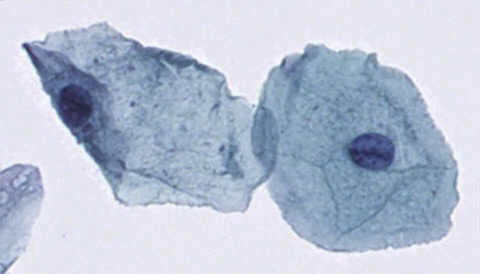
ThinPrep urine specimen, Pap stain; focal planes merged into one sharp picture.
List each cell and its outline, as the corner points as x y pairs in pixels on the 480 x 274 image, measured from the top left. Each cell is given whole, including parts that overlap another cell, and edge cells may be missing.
Superficial squamous epithelial cell at [24 43 24 49 32 59 43 90 50 97 55 111 70 133 97 162 122 205 184 205 208 207 221 213 242 213 248 209 253 192 269 179 278 156 280 125 268 110 259 107 254 109 248 100 234 95 226 77 214 68 188 55 158 47 145 47 123 36 106 23 94 23 82 29 56 31 43 41]
Superficial squamous epithelial cell at [283 58 270 71 260 91 252 127 252 149 268 172 268 193 279 206 289 226 302 239 325 251 335 253 379 251 387 247 410 247 442 239 452 225 450 215 458 201 458 167 450 145 431 119 420 91 412 79 400 70 382 64 376 55 357 49 332 51 324 45 311 43 302 53]
In this view: 2 superficial squamous cells.